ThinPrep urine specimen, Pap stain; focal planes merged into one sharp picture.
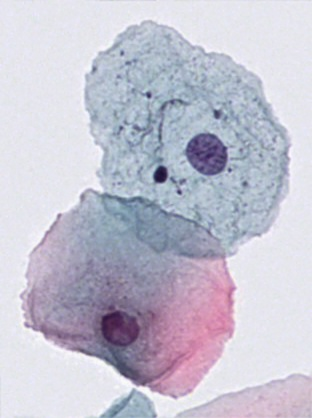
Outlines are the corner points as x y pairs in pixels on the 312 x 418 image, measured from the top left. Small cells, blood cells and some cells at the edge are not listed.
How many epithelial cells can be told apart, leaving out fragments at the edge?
In this view: 2 superficial squamous cells.
Superficial squamous cell at [143 21 120 33 113 45 97 56 86 78 84 102 90 115 90 134 102 149 102 161 98 170 100 184 107 195 116 201 135 233 153 249 192 261 223 259 237 250 244 241 264 235 278 219 280 205 290 189 290 135 277 120 264 97 264 87 255 74 223 53 203 51 166 25]
Superficial squamous cell at [89 189 81 194 74 209 54 219 48 233 29 257 26 287 22 293 24 323 60 348 106 361 138 387 146 387 168 397 186 397 222 357 224 348 236 331 236 284 226 265 226 253 211 232 197 223 169 212 150 199 120 197]